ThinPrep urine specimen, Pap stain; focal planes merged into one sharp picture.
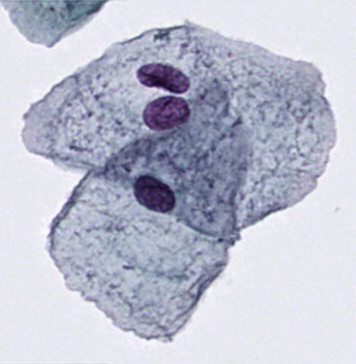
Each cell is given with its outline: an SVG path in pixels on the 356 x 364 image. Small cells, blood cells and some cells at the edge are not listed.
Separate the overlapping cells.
Cells identified: 2 superficial squamous cells.
Superficial squamous cell at d="M27 112L22 126V142L32 153L46 157L66 172H82L88 176H99L114 184H125L138 202L148 210L162 216H173L200 234L230 244L238 240L241 228L261 221L268 214L295 205L312 192L328 164L330 150L338 137L334 112L324 94L322 74L315 65L302 60L282 58L250 42L226 38L190 22L169 28H150L135 38L119 41L100 58L58 82Z"
Superficial squamous cell at d="M210 78H204L198 84L190 106L174 125L123 148L95 168L64 203L48 230L49 249L58 261L59 270L67 279V288L81 291V298L96 302L101 312L108 315L118 329L134 331L138 336L166 344L172 343L181 333L196 309L199 298L225 272L230 251L241 242L235 207L248 174L250 130L228 104L224 86Z"